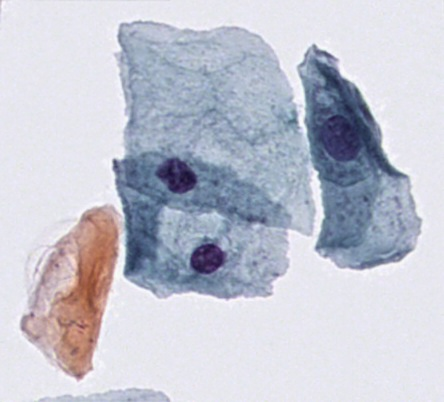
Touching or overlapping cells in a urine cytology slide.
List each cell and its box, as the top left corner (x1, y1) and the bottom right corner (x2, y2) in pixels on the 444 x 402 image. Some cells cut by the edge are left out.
Superficial squamous cell at x1=114, y1=21, x2=316, y2=235
Superficial squamous cell at x1=298, y1=45, x2=422, y2=269
Superficial squamous cell at x1=113, y1=153, x2=290, y2=299
Superficial squamous cell at x1=20, y1=205, x2=122, y2=379
In this view: 4 superficial squamous cells.